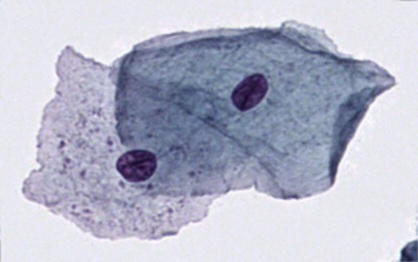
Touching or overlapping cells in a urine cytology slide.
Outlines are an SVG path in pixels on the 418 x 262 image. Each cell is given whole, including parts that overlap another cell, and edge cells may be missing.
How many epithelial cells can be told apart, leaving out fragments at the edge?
In this view: 2 superficial squamous cells.
1. Superficial squamous epithelial cell: d="M395 78L373 61L339 55L333 41L322 30L297 21H285L277 29L220 27L160 35L135 46L111 68L115 84V123L119 138L129 153L165 188L178 193H203L213 197L226 191L254 187L261 193L278 199H304L330 189L337 177V166L372 100L395 85Z"
2. Superficial squamous epithelial cell: d="M63 49L55 66L59 77L55 95L45 106L37 135V167L33 173L28 174L21 188L27 199L69 219L95 237L162 239L172 236L189 223L203 220L215 197L237 189V178L249 162L248 155L224 134L215 120L213 106L205 95L195 89L167 83H151L127 74L117 65L106 67L71 47Z"